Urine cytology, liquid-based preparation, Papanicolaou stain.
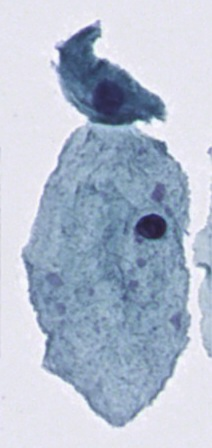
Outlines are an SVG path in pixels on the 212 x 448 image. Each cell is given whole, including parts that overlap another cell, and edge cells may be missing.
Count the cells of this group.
2 superficial squamous cells.
Superficial squamous cell at d="M61 44L58 78L62 92L90 121L106 126H127L144 120H166V108L158 96L143 89L120 67L95 56L94 42L102 31L99 24L89 25Z"
Superficial squamous cell at d="M93 122L84 124L71 133L62 147L58 163L46 180L32 232L22 251V262L28 274L29 301L36 312L38 326L46 336L42 365L48 372L79 391L92 410L110 426L121 428L158 396L174 372L179 356L190 343V316L186 306L190 278L184 261V235L190 222V185L181 166L170 156L166 144L160 139L152 138L127 125Z"